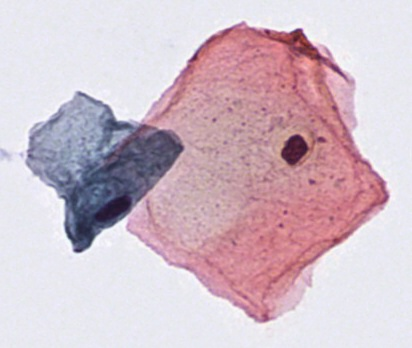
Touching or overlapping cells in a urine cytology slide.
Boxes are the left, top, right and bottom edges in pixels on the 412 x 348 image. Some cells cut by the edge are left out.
- left=24, top=92, right=180, bottom=252: superficial squamous epithelial cell
- left=100, top=22, right=390, bottom=322: superficial squamous epithelial cell
In this view: 2 superficial squamous cells.